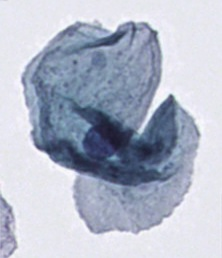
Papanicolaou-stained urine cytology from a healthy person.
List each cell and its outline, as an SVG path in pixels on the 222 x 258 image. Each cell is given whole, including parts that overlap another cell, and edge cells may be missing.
- d="M146 23L127 21L113 31H107L97 21L73 23L51 40L29 63L21 81L25 103L29 107L31 141L36 148L57 163L79 173H101L111 162L126 156L145 121L154 93L161 83L159 39L152 27Z": superficial squamous epithelial cell
- d="M175 98L167 96L162 100L139 135L107 117H100L93 123L84 143L78 176L73 184L77 211L93 232L144 231L166 220L187 195L193 181V165L201 143V132Z": superficial squamous epithelial cell
2 superficial squamous cells.